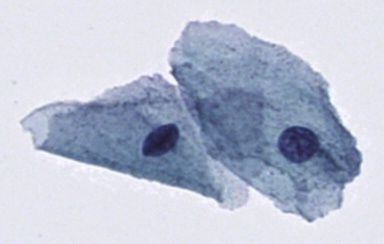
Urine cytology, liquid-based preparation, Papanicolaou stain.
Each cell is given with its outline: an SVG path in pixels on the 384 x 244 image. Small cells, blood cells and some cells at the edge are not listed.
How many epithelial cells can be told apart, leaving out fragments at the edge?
Cells identified: 2 superficial squamous cells.
- d="M190 22L169 52L168 63L182 96L200 127L205 148L242 182L268 196L282 212L296 214L306 221L314 222L338 210L344 201V186L362 170V154L355 137L342 124L330 101V89L324 76L284 46L259 40L238 26L210 20Z": superficial squamous cell
- d="M22 121L23 129L30 133L38 150L104 166L136 178L194 190L214 199L222 208L236 210L246 204L250 194L248 187L254 186L265 172L272 151L271 138L264 127V109L258 97L236 88L178 87L162 74L142 76L131 84L106 90L102 96L89 102H53L36 109Z": superficial squamous cell